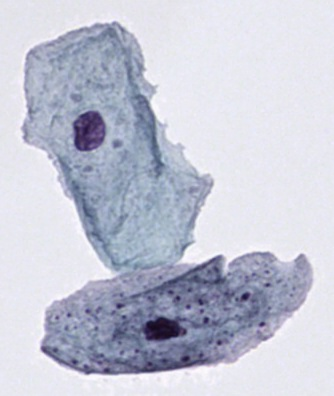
ThinPrep urine specimen, Pap stain; focal planes merged into one sharp picture.
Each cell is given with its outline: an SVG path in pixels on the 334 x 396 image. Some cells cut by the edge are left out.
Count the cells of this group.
2 superficial squamous cells.
1. Superficial squamous epithelial cell: d="M31 48L25 59L27 116L21 128V136L29 146L45 151L52 160L60 184L75 202L83 230L101 262L118 274L157 270L179 263L193 242L197 214L213 186V180L199 173L187 162L183 150L168 140L165 128L155 118L150 103L155 89L145 80L143 54L133 34L117 22H100L72 30L51 42Z"
2. Superficial squamous epithelial cell: d="M313 268L306 257L300 256L292 262H281L275 254L265 250L241 255L228 264L221 256L197 266L136 264L113 278L93 280L67 298L51 304L43 319L45 334L41 338V352L67 369L83 374L107 376L229 364L257 348L261 342L269 340L304 303L313 284Z"